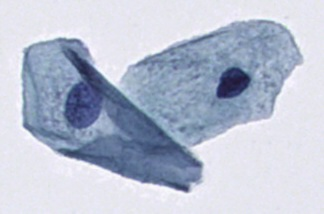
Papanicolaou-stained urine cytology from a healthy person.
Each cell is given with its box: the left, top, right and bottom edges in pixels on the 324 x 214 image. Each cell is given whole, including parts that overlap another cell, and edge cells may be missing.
Superficial squamous epithelial cell at left=108, top=20, right=304, bottom=154
Superficial squamous epithelial cell at left=22, top=38, right=204, bottom=193
2 superficial squamous cells.